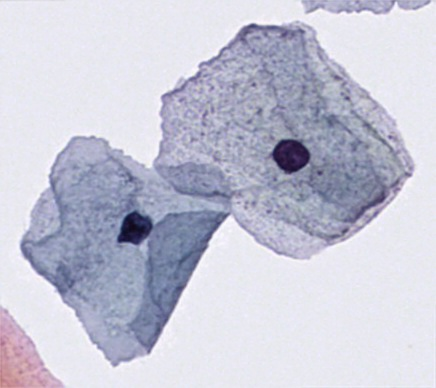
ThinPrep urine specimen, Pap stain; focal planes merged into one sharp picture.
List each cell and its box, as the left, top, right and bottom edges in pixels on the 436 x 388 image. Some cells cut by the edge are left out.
1. Superficial squamous cell: left=154, top=22, right=414, bottom=260
2. Superficial squamous cell: left=20, top=136, right=230, bottom=366
Cells identified: 2 superficial squamous cells.